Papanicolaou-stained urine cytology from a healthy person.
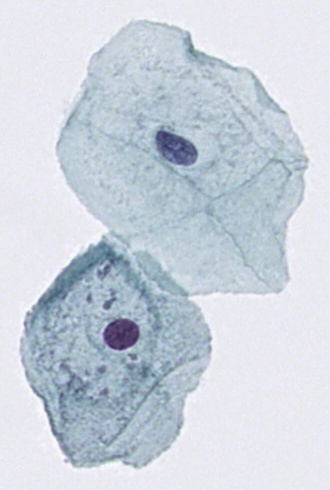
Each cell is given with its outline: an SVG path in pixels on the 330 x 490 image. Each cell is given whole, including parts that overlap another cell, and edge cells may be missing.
- d="M125 26L91 57L87 79L79 91L73 111L63 125L57 143V157L69 187L104 224L115 243L131 255L143 275L171 294L198 297L208 293L263 295L280 292L289 283V267L285 257L287 223L303 199V174L307 167L303 145L291 128L289 118L268 95L254 72L198 51L193 45L190 34L181 27L144 19Z": superficial squamous epithelial cell
- d="M109 233L70 262L25 317L19 351L27 381L41 398L49 417L51 431L70 464L75 467H95L119 461L130 467H145L170 448L179 435L183 425L185 400L201 383V377L210 363L211 331L197 305L182 294L152 254L147 251H131L124 242Z": superficial squamous epithelial cell
In this view: 2 superficial squamous cells.